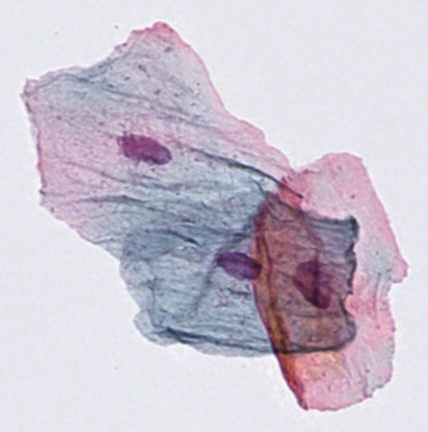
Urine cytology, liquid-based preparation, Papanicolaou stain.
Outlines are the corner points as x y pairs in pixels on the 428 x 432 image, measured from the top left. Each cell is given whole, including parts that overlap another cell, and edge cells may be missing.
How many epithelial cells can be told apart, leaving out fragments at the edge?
Cells identified: 3 superficial squamous cells.
Superficial squamous cell at [164 22 130 33 126 41 114 48 100 64 90 68 74 66 46 72 26 82 22 89 22 102 30 121 38 156 41 204 50 214 70 225 83 239 106 249 123 262 150 262 165 255 186 239 227 243 253 242 255 235 269 222 274 209 285 204 284 189 292 175 288 158 268 144 256 126 233 117 224 108 200 56]
Superficial squamous cell at [357 225 346 218 334 218 304 209 285 184 272 187 250 205 240 226 231 224 211 208 186 200 176 200 165 208 145 206 129 198 112 198 100 202 102 206 125 206 130 208 127 228 108 242 108 248 119 257 120 274 128 291 140 305 141 311 136 317 136 324 143 335 162 346 184 344 198 352 231 358 263 358 271 354 283 358 297 354 336 350 350 340 352 320 346 302 359 267 356 254]
Superficial squamous cell at [344 152 324 154 306 167 293 171 258 205 247 228 227 239 222 251 223 261 252 282 256 310 270 346 278 358 280 372 299 406 306 410 337 412 365 401 378 388 386 386 392 378 396 324 388 292 392 282 403 280 408 274 406 260 398 249 390 221 372 188 366 168 357 156]